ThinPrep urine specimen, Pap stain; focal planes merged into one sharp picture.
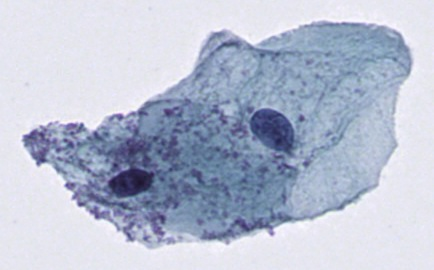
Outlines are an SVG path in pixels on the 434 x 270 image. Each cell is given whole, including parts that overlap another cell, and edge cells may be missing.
- d="M403 37L385 25L332 21L303 25L269 37L257 45L249 44L231 31H214L206 36L197 64L188 78L149 100L135 115V160L149 173L153 181V193L163 207L173 237L230 243L287 221H305L328 211H339L374 190L379 183L383 165L397 145L393 123L399 88L410 73L413 57Z": superficial squamous cell
- d="M34 131L35 145L42 161L55 168L65 179L73 201L94 217L115 225L127 238L150 249H157L173 241L229 243L244 235L275 226L282 219L289 189L297 172L291 153L284 148L265 141L247 129L234 127L217 111L193 102L177 101L166 95L154 97L134 114L112 115L94 131L77 123H52Z": superficial squamous cell
Cells identified: 2 superficial squamous cells.